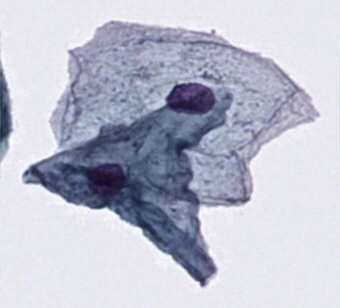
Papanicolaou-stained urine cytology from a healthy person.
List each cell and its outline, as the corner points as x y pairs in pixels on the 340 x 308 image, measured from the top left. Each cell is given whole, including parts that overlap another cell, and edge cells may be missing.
Superficial squamous cell at [50 125 60 146 59 155 72 166 93 172 118 168 130 184 162 202 240 206 249 199 252 191 248 162 264 144 282 132 300 124 314 122 318 118 318 111 305 91 276 63 262 55 234 47 219 34 150 24 110 22 100 26 90 41 70 51 68 86 52 113]
Superficial squamous cell at [231 92 213 88 193 100 159 107 131 123 107 125 93 141 30 166 25 172 24 181 27 185 43 187 52 194 62 195 74 206 96 210 114 208 124 222 140 227 152 245 172 256 194 278 199 288 207 288 217 277 218 267 210 256 210 248 204 235 199 198 190 189 194 168 186 151 201 143 215 127 226 123 226 107]
Cells identified: 2 superficial squamous cells.